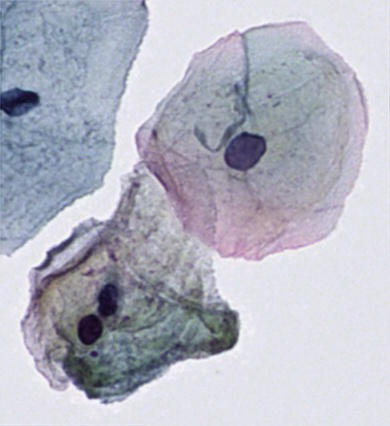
Urine cytology, liquid-based preparation, Papanicolaou stain.
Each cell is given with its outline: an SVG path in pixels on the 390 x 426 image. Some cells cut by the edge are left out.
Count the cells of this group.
Cells identified: 3 superficial squamous cells.
- d="M144 2L22 3L15 5L5 14L1 51V77L5 89L0 99V247L3 255L16 251L36 236L59 211L80 197L95 192L104 183L115 151V122L127 76L149 25V12Z": superficial squamous epithelial cell
- d="M302 21L271 23L243 33H230L191 59L181 82L157 105L151 119L138 128L134 136L138 155L152 176L161 183L185 231L226 259L261 261L277 251L301 249L325 239L335 229L343 213L345 199L357 181L369 127L365 91L348 64L322 42L310 25Z": superficial squamous epithelial cell
- d="M194 164L170 163L161 159L141 160L123 176L119 203L107 221H81L69 239L48 252L42 264L29 274L31 298L21 322L23 342L33 355L35 365L55 390L64 391L73 383L87 397L105 403H118L141 386L164 376L179 361L205 359L224 353L236 345L241 326L239 317L220 295L215 277V196L207 176Z": superficial squamous epithelial cell